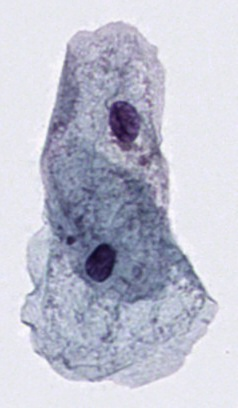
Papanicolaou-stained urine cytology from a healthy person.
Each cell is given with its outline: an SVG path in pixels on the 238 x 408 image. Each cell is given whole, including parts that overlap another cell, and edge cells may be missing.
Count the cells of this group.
2 superficial squamous cells.
1. Superficial squamous epithelial cell: d="M110 22L92 32H79L68 42L57 88V99L49 120L47 139L39 164L45 189L43 214L49 228L65 250L71 266L92 291L107 300L142 302L158 297L164 290L170 257L167 241L169 166L161 152L165 68L154 46L146 41L139 30L127 22Z"
2. Superficial squamous epithelial cell: d="M96 166L60 201L49 218V224L30 240L27 246V272L35 285L22 304L19 318L31 330L33 350L65 379L75 382L113 380L122 386L138 388L179 370L197 341L209 330L219 308L195 274L187 256L179 250L167 211L156 205L143 180L112 166Z"